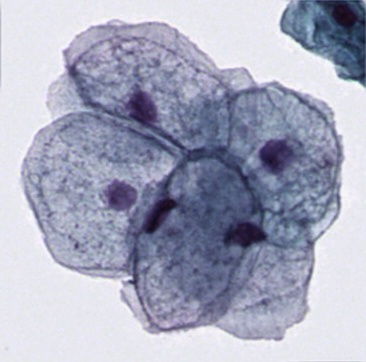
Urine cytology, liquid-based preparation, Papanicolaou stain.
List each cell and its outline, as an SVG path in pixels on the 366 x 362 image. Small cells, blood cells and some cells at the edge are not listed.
1. Superficial squamous cell: d="M64 50L65 73L52 83L47 92L46 103L53 115L54 125L77 148L112 161L124 158L131 149L161 151L179 161L187 157L233 156V138L253 103L255 92L253 77L247 69H219L186 36L159 21L103 23L79 34Z"
2. Superficial squamous cell: d="M235 91L209 115L208 142L193 155L204 168L219 176V181L211 187L210 195L223 215L228 235L246 245L270 243L276 247H304L314 244L335 223L341 211V168L345 151L336 129L333 109L320 99L289 89L277 81Z"
3. Superficial squamous cell: d="M60 115L36 132L21 169V187L35 215L46 249L59 264L82 275L114 279L128 277L143 258L150 236L175 202L177 180L182 165L195 155L183 152L173 143L115 115L91 109H80Z"
4. Superficial squamous cell: d="M190 155L148 194L133 217L129 233L131 278L121 287V298L141 327L153 335L217 325L239 338L280 341L288 329L302 321L309 311L307 291L315 264L313 241L305 237L296 244L284 245L276 238L274 228L277 217L267 204L259 185L245 171L240 158L226 149H205Z"
In this view: 4 superficial squamous cells.